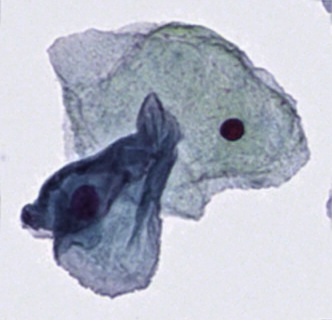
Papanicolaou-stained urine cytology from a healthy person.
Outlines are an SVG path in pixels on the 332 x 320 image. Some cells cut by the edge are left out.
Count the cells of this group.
Cells identified: 2 superficial squamous cells.
- d="M48 50L52 68L62 86L66 112L64 146L69 156L99 158L110 166L140 163L144 168L146 198L158 213L200 220L214 194L228 188H276L286 184L310 159V147L294 98L280 88L269 72L251 63L239 47L208 27L181 22H134L118 30H86L63 36Z": superficial squamous cell
- d="M156 100L144 108L136 131L116 140L105 150L75 160L45 181L35 203L24 207L20 214V221L30 234L36 238L51 240L52 254L58 266L72 274L84 287L107 298L146 289L156 274L160 260V200L174 166L176 142L180 131L174 118Z": superficial squamous cell